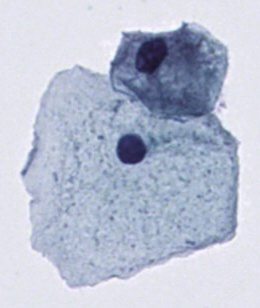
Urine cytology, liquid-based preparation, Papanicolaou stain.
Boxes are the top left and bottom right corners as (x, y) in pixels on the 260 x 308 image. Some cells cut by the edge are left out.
1. Superficial squamous epithelial cell: (110, 24), (228, 120)
2. Superficial squamous epithelial cell: (22, 66), (240, 288)
2 superficial squamous cells.